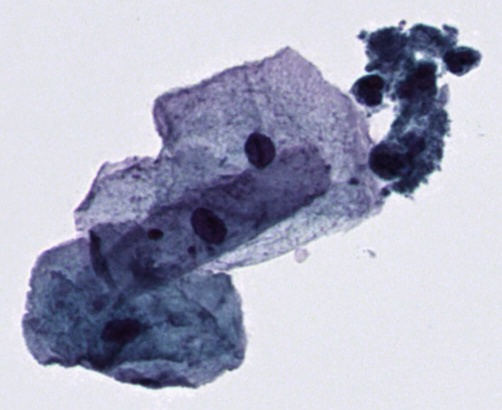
Urine cytology, liquid-based preparation, Papanicolaou stain.
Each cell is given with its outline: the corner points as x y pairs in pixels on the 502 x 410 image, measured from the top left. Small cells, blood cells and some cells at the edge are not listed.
- [366 121 343 93 321 78 311 65 287 46 253 63 224 69 205 81 169 91 155 101 151 109 152 121 160 134 160 148 153 168 155 184 152 210 140 218 138 226 138 252 142 262 149 268 171 271 240 270 271 263 319 236 366 223 381 209 378 169]: superficial squamous epithelial cell
- [322 156 309 144 292 144 271 151 258 164 244 170 230 166 229 161 216 159 207 144 196 139 184 139 168 144 156 158 127 158 117 164 104 163 83 203 76 210 76 228 82 261 75 276 75 285 91 291 98 303 122 303 236 255 325 194 329 173]: superficial squamous epithelial cell
- [37 257 32 269 31 284 25 296 23 326 28 346 40 363 46 366 81 367 131 384 156 389 173 385 197 389 241 364 245 348 245 325 241 299 232 287 231 277 198 266 190 256 156 248 138 220 97 222 90 233 54 245]: superficial squamous epithelial cell
Cells identified: 3 superficial squamous cells.